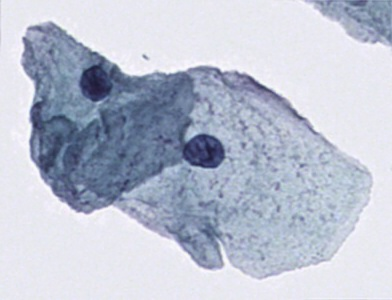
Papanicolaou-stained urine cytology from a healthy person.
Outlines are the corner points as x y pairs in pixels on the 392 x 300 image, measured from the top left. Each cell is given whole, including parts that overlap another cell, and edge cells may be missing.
1. Superficial squamous cell: [40 22 25 31 22 39 22 66 36 86 36 95 30 110 30 158 57 197 75 211 90 214 114 203 182 156 190 130 194 90 190 77 185 72 152 72 146 76 125 74 55 23]
2. Superficial squamous cell: [105 110 100 122 98 142 88 161 89 180 108 203 115 204 118 210 148 230 178 242 198 266 208 270 220 270 226 259 250 277 263 280 304 266 322 264 336 254 370 198 372 174 367 167 319 135 284 96 276 94 244 73 231 70 222 72 213 66 197 66 187 72 168 75 148 96 126 104 110 106]
Cells identified: 2 superficial squamous cells.